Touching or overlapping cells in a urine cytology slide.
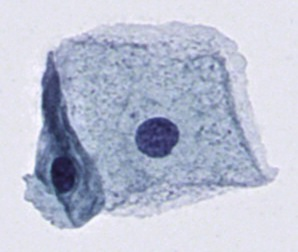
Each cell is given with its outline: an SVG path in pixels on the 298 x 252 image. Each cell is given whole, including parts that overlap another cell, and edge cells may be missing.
1. Superficial squamous epithelial cell: d="M233 40L213 27L169 22L160 26H97L90 32L63 41L50 55L43 77L45 126L62 144L73 162V173L57 182V192L61 199L73 208H86L94 214L104 212L117 218H150L167 210L207 200L229 188H251L273 181L279 171L267 159L247 94L245 58Z"
2. Superficial squamous epithelial cell: d="M49 61L43 78L41 96L43 127L37 140L35 170L25 179V200L55 227L80 228L95 218L103 208V180L97 166L83 150L79 138L67 121L59 72Z"
2 superficial squamous cells.